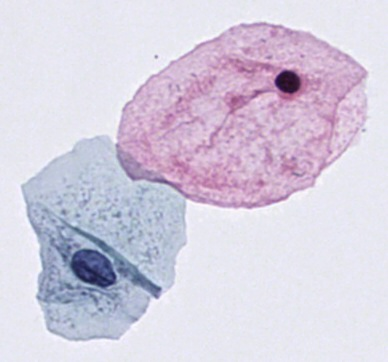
Touching or overlapping cells in a urine cytology slide.
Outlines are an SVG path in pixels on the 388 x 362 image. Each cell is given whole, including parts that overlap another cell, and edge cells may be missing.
Superficial squamous epithelial cell at d="M368 73L350 56L306 31H296L270 23H245L234 26L220 36L200 44L152 76L136 91L122 111L116 135L118 160L131 178L165 183L194 203L225 209H261L266 205L280 203L297 191L311 188L320 173L362 135L368 118V100L364 90Z"
Superficial squamous epithelial cell at d="M104 135L78 141L71 152L56 158L22 185L28 219L40 241L42 271L38 275L36 299L44 311L49 331L71 341L120 339L127 328L142 317L151 301L172 287L176 255L187 242L184 221L186 201L177 188L147 170Z"
Cells identified: 2 superficial squamous cells.